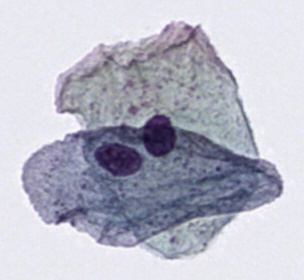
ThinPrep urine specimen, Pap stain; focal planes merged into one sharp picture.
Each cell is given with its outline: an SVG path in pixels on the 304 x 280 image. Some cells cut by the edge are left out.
- d="M172 22L160 35L113 45L101 44L58 77L56 110L60 115L72 113L77 117L83 132V148L89 162L85 175L101 190L104 201L135 235L136 241L160 258L185 259L204 253L215 237L237 216L259 184L255 168L261 155L241 102L238 81L231 68L221 59L219 50L201 24L195 23L187 27Z": superficial squamous cell
- d="M284 184L278 170L269 162L228 150L204 134L176 126L166 116L150 120L141 128L108 124L73 132L62 140L36 150L26 160L22 170V186L38 216L46 223H67L104 246H141L157 256L171 260L206 252L232 217L274 201L284 190Z": superficial squamous cell
2 superficial squamous cells.